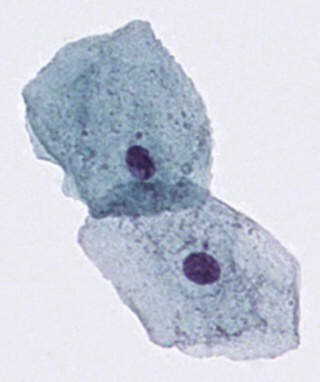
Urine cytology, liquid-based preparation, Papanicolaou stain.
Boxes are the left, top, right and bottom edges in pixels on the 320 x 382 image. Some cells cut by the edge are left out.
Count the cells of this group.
Cells identified: 2 superficial squamous cells.
Superficial squamous cell at left=22, top=19, right=213, bottom=217
Superficial squamous cell at left=76, top=181, right=300, bottom=361